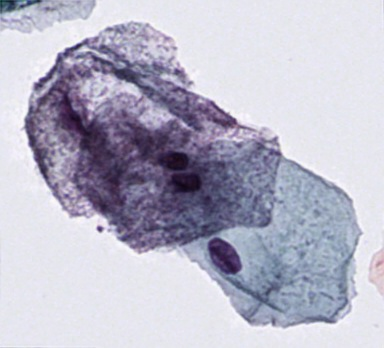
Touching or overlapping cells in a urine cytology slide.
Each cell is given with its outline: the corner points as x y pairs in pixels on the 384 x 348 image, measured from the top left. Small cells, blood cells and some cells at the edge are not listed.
1. Superficial squamous cell: [114 25 85 39 45 69 30 97 28 136 46 183 69 221 76 224 96 223 135 252 168 254 178 248 167 248 156 209 156 198 169 173 180 162 219 142 231 142 236 146 266 146 283 157 281 143 274 133 240 122 199 96 164 32 149 25]
2. Superficial squamous cell: [169 173 156 198 156 209 167 248 178 248 190 261 205 269 222 288 242 318 254 326 291 328 296 324 309 322 334 324 349 314 356 293 354 249 360 239 360 228 356 222 354 203 344 190 266 146 236 146 231 142 219 142 208 146 190 159 180 162]
Cells identified: 2 superficial squamous cells.